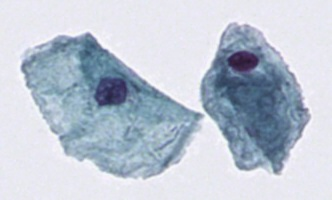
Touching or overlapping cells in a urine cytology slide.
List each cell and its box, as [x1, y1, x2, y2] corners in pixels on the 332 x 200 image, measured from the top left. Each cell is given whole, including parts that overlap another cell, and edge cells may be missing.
Superficial squamous epithelial cell at [200, 22, 312, 174]
Superficial squamous epithelial cell at [20, 32, 204, 178]
Cells identified: 2 superficial squamous cells.